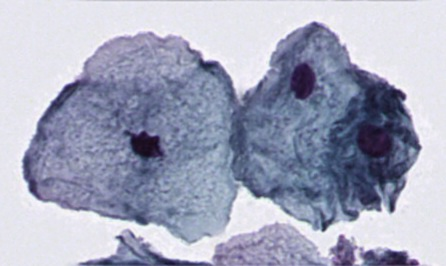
Urine cytology, liquid-based preparation, Papanicolaou stain.
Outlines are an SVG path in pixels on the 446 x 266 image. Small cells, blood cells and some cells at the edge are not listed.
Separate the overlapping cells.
Cells identified: 2 superficial squamous cells.
Superficial squamous epithelial cell at d="M309 23L286 36L277 45L271 55L268 71L260 83L239 102L231 119V172L253 196L271 200L287 215L323 231L337 221H354L363 211L377 209L383 213H392L397 205V198L405 187L407 169L419 152L418 142L402 144L398 139L400 135H409L412 130L411 117L405 108L402 92L393 89L383 78L355 67L342 42L328 27L321 23Z"
Superficial squamous epithelial cell at d="M114 37L87 59L80 77L57 95L37 124L34 139L23 159V177L29 191L37 198L57 203L65 209L94 211L103 217L127 219L144 225L160 224L177 239L187 243L221 234L229 222L239 191V174L249 155L247 126L239 110L235 87L229 73L221 63L207 61L178 35L160 37L145 31L132 37Z"